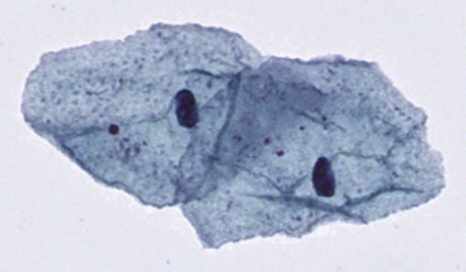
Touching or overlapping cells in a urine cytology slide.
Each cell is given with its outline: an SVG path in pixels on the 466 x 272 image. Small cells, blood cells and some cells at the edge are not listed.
- d="M45 53L36 69L29 74L21 100L24 120L37 134L51 142L99 184L123 190L147 206L168 208L209 198L227 186L236 174L257 166L264 156L269 127L263 109L272 94L273 78L260 53L247 40L231 30L199 24L159 22L122 40H101Z": superficial squamous epithelial cell
- d="M426 113L406 101L374 62L349 60L337 54L305 62L293 58H267L260 67L244 73L231 86L229 116L212 139L204 144H197L183 158L177 172V199L181 210L196 230L201 244L207 248H219L228 242H239L257 236H305L318 226L330 222L369 224L395 212L421 206L438 195L445 186L442 156L427 144Z": superficial squamous epithelial cell
Cells identified: 2 superficial squamous cells.